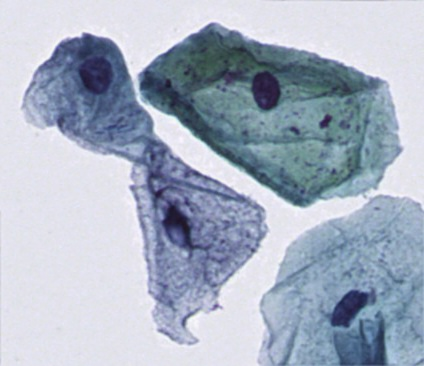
Touching or overlapping cells in a urine cytology slide.
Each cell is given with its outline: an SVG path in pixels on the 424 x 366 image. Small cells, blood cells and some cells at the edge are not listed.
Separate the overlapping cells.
Cells identified: 3 superficial squamous cells.
- d="M62 40L56 45L52 57L34 73L22 101L23 117L30 125L40 129L58 128L70 141L86 151L99 155H115L134 163L140 161L146 146L154 137V130L148 111L136 98L134 83L119 49L108 38L90 33Z": superficial squamous cell
- d="M136 81L144 103L156 111L177 117L220 157L296 207H308L320 199L354 197L372 192L380 184L388 165L402 151L398 123L386 81L370 77L336 61L322 59L314 53L258 43L218 23H212L186 37L177 46L156 57Z": superficial squamous cell
- d="M156 137L145 157L134 165L132 171V193L136 199L138 218L144 235L148 289L156 304L154 323L171 340L182 345H194L196 340L186 327L188 319L201 311H213L220 305V290L255 254L266 237V212L238 191L196 172Z": superficial squamous cell